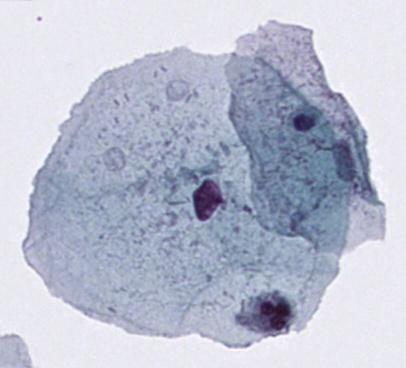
ThinPrep urine specimen, Pap stain; focal planes merged into one sharp picture.
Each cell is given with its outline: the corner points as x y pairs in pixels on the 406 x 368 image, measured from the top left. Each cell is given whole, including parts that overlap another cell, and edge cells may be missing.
1. Superficial squamous epithelial cell: [240 38 235 46 235 53 229 56 225 67 229 87 227 113 235 134 249 154 251 200 261 224 283 236 299 236 315 248 334 256 341 256 367 242 381 240 385 235 385 204 369 175 367 135 346 99 327 86 310 29 293 24 269 22 253 34]
2. Superficial squamous epithelial cell: [103 73 94 81 84 98 72 108 70 116 59 130 57 144 33 180 29 201 29 232 23 244 23 256 41 276 52 295 63 299 85 315 101 322 115 324 129 334 165 338 199 334 233 348 245 348 263 336 275 336 290 328 305 326 319 307 326 288 339 272 339 256 347 249 349 226 348 185 335 164 325 124 318 113 301 101 292 86 273 66 249 54 197 54 180 46 167 52 149 54 126 66]
In this view: 2 superficial squamous cells.